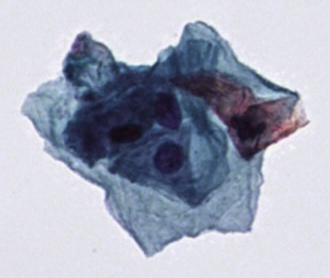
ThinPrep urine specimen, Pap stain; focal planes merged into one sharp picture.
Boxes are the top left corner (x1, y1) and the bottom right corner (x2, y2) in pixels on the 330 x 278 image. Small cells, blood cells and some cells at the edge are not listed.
Superficial squamous cells: x1=170, y1=68, x2=310, y2=161; x1=61, y1=29, x2=232, y2=211; x1=22, y1=21, x2=299, y2=258
In this view: 3 superficial squamous cells.